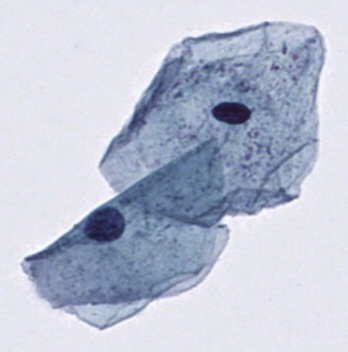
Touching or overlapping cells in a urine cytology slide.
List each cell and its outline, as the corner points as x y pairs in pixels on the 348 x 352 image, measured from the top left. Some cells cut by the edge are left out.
1. Superficial squamous cell: [322 34 304 24 263 22 234 32 212 32 196 38 184 38 169 49 163 65 136 105 135 112 108 146 100 162 102 175 123 198 150 214 192 226 211 226 223 214 247 216 294 202 300 195 304 178 310 174 318 158 319 122 316 95 320 70 326 56]
2. Superficial squamous cell: [218 148 210 142 190 148 90 213 43 251 24 258 22 268 43 299 58 310 72 312 97 329 106 330 139 314 148 302 178 296 205 279 230 238 229 227 221 220 228 210 226 170]
In this view: 2 superficial squamous cells.